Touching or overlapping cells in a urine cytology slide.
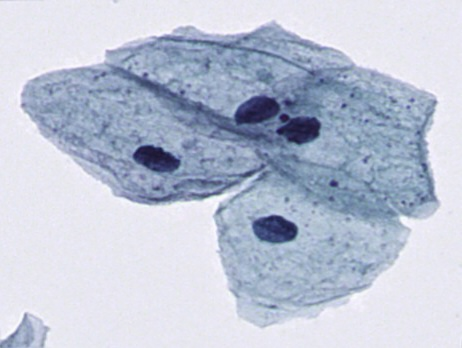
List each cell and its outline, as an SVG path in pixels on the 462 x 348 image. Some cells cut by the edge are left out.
1. Superficial squamous cell: d="M107 52L105 65L124 87L135 94L155 99L179 122L201 137L249 145L259 152L265 167L297 184L311 200L325 209L365 220H384L389 216L426 218L439 206L425 139L437 105L435 96L380 72L357 68L339 51L295 36L275 22H268L245 34L211 36L186 26L171 34L135 40Z"
2. Superficial squamous cell: d="M22 90L21 107L32 117L44 137L69 154L85 172L104 182L117 196L144 204L195 202L228 194L241 188L245 181L267 165L263 148L227 116L108 62L47 72L29 80Z"
3. Superficial squamous cell: d="M408 228L380 198L348 183L327 168L302 164L267 162L262 171L242 189L223 200L213 214V220L217 224L219 254L229 289L237 300V312L243 320L260 328H268L293 318H315L327 307L340 304L355 293L368 289L376 277L390 268L411 235Z"
In this view: 3 superficial squamous cells.